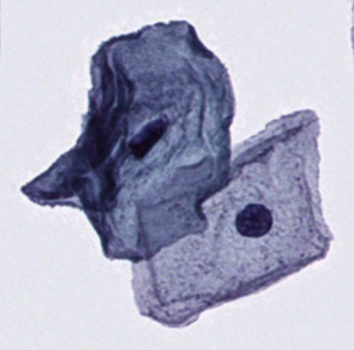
ThinPrep urine specimen, Pap stain; focal planes merged into one sharp picture.
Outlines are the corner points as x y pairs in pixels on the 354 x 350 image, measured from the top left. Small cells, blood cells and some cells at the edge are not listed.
Superficial squamous epithelial cell at [187 21 153 23 134 33 111 38 100 46 90 62 89 107 83 116 83 130 78 143 44 173 21 188 27 198 39 205 81 209 97 230 103 253 111 259 142 261 151 258 169 243 201 229 203 220 199 212 200 201 226 184 233 175 230 135 235 115 233 85 224 65 201 43 193 25]
Superficial squamous epithelial cell at [313 111 304 109 275 119 264 130 238 144 229 154 219 159 181 167 163 179 154 192 139 203 135 209 135 230 130 258 133 260 131 280 135 305 143 317 171 329 183 329 205 310 269 289 289 275 322 259 329 252 333 243 333 233 323 219 319 193 317 139 321 127]
2 superficial squamous cells.